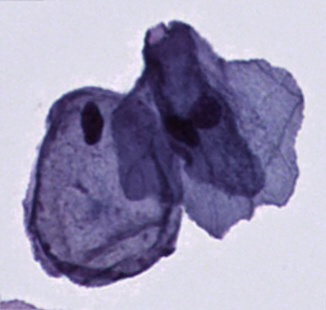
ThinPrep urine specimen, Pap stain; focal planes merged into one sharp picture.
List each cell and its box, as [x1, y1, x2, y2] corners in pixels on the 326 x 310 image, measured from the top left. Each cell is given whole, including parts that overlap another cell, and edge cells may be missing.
Superficial squamous cells: [111, 21, 305, 239]; [23, 85, 183, 287]
Cells identified: 2 superficial squamous cells.